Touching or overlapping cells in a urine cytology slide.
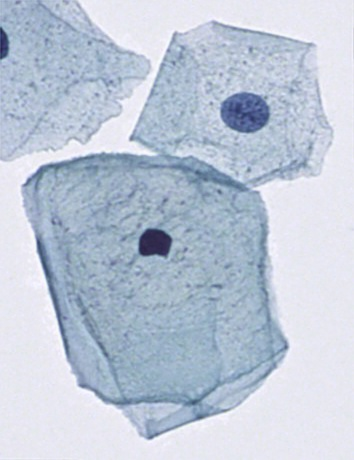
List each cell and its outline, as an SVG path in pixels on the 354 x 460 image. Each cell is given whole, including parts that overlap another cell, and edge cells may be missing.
1. Superficial squamous epithelial cell: d="M172 37L141 110V116L131 134V141L135 146L171 159L195 182L227 186L236 190L257 188L277 180L312 178L321 173L323 158L333 140V128L323 112L317 82V49L311 42L225 26L213 20L192 30L178 32Z"
2. Superficial squamous epithelial cell: d="M43 164L25 180L21 194L25 214L35 232L37 252L55 308L65 354L79 386L95 393L102 401L121 408L137 432L145 438H153L195 420L232 410L257 390L283 362L289 349V342L279 323L277 299L273 289V268L267 250L269 219L261 194L199 160L170 154L141 156L101 152Z"
In this view: 2 superficial squamous cells.